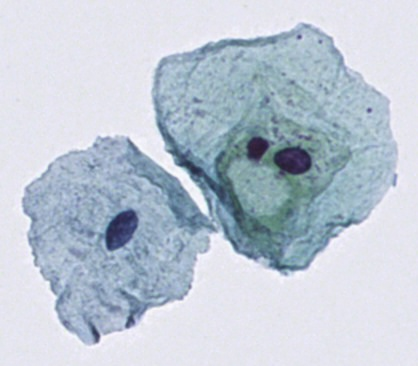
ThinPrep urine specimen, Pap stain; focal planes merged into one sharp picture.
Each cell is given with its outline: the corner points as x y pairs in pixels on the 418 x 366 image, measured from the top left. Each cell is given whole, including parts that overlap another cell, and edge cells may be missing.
Superficial squamous epithelial cell at [306 23 276 35 255 39 223 39 187 53 168 55 156 66 151 91 155 123 164 147 173 161 188 172 209 199 212 220 216 227 225 233 238 253 261 266 281 273 294 273 305 269 333 237 347 227 363 221 397 181 397 145 389 127 388 100 369 87 359 73 345 67 343 57 326 33]
Superficial squamous epithelial cell at [124 135 100 137 85 151 65 153 27 186 21 202 23 211 31 218 27 238 33 249 33 259 55 294 57 317 64 328 88 345 95 345 108 333 131 329 139 323 148 308 178 301 186 296 193 283 195 263 198 257 208 250 213 237 212 223 199 211 183 185]
2 superficial squamous cells.